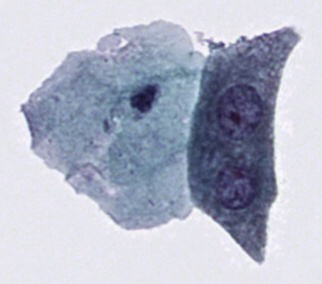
Papanicolaou-stained urine cytology from a healthy person.
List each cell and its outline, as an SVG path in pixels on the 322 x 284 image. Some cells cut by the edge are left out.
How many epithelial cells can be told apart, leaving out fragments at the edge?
In this view: 2 superficial squamous cells.
- d="M167 20L119 28L101 39L95 49L71 53L30 95L21 108L31 134V150L47 165L62 172L75 190L94 198L112 221L126 230H144L187 218L194 206L191 183L195 132L201 106L210 95L213 83L208 60L196 52L188 33L179 24Z": superficial squamous epithelial cell
- d="M291 26L252 38H241L212 53L205 63L199 103L191 122L187 170L191 202L195 208L223 226L250 258L259 264L264 260L267 250L269 210L279 192L275 176V103L285 63L291 50L301 40L298 29Z": superficial squamous epithelial cell